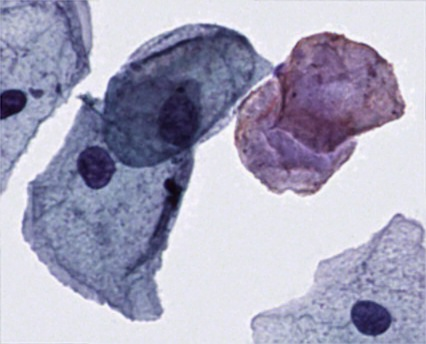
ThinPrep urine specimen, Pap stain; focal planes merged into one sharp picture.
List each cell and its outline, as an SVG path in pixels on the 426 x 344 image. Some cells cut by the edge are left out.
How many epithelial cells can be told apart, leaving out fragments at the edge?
In this view: 3 superficial squamous cells.
Superficial squamous epithelial cell at d="M237 29L216 22H192L167 29L140 45L111 76L101 96L99 121L109 150L128 166L142 172L140 168L161 167L183 161L212 142L230 124L264 79L275 70Z"
Superficial squamous epithelial cell at d="M87 96L77 110V116L61 148L46 169L27 186L29 200L21 232L39 260L61 283L84 298L111 307L127 319L154 322L163 312L156 277L191 179L195 162L193 143L183 120L172 110L139 104H107Z"
Superficial squamous epithelial cell at d="M422 224L399 214L359 248L345 250L321 261L315 270L313 287L303 298L261 312L254 317L250 324L254 341L423 343L425 233Z"